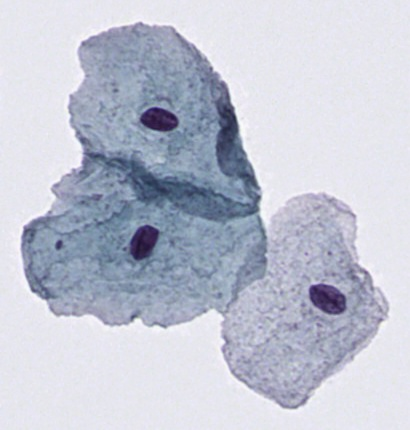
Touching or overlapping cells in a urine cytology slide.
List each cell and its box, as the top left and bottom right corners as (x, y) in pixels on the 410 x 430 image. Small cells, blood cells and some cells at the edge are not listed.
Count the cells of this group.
3 superficial squamous cells.
- (69, 23), (261, 223): superficial squamous epithelial cell
- (21, 153), (267, 327): superficial squamous epithelial cell
- (221, 193), (389, 409): superficial squamous epithelial cell